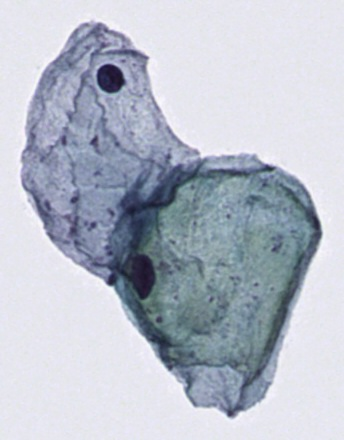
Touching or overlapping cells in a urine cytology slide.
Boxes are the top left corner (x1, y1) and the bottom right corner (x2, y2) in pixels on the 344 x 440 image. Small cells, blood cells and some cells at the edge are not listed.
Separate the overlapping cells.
2 superficial squamous cells.
Superficial squamous cells: x1=20, y1=22, x2=200, y2=282; x1=110, y1=154, x2=322, y2=416